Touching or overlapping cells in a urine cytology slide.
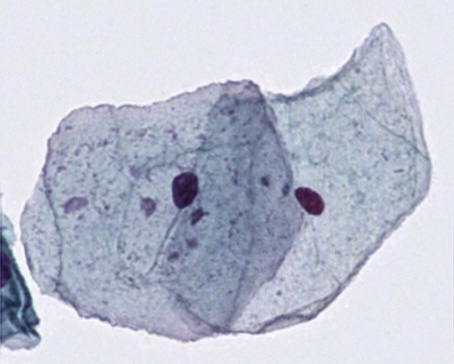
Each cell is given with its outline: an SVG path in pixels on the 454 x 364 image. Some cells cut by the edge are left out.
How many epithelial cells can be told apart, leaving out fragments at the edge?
2 superficial squamous cells.
1. Superficial squamous epithelial cell: d="M386 24H380L368 34L340 71L327 78L319 77L308 81L295 94L283 95L273 92L241 100L224 93L209 112L201 145L195 157L194 172L184 193L183 210L147 278L148 285L164 287L177 298L185 324L196 336L216 338L242 334L258 338L283 327L306 324L325 312L364 271L391 235L419 211L432 183L431 158L425 144L422 115L407 70L405 52Z"
2. Superficial squamous epithelial cell: d="M258 86L249 80H232L207 84L149 106L98 104L77 108L65 116L47 142L45 165L32 196L23 208L19 222L21 244L29 270L39 290L69 305L81 318H95L106 324L130 330H145L150 334L180 342H196L201 338L238 331L245 310L261 286L280 270L295 246L307 218V211L295 192V174L289 150Z"